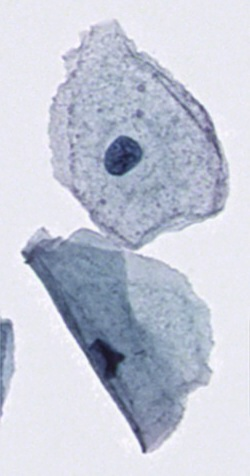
ThinPrep urine specimen, Pap stain; focal planes merged into one sharp picture.
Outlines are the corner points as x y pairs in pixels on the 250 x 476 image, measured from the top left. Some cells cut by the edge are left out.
Superficial squamous epithelial cell at [109 20 86 30 78 47 65 55 69 73 55 92 51 103 47 136 51 150 51 168 56 180 80 201 90 214 91 222 113 244 124 250 135 251 164 232 175 232 220 214 229 197 229 168 213 122 203 106 171 73 139 51 126 37 117 21]
Superficial squamous epithelial cell at [41 228 31 236 23 248 23 260 47 289 60 316 89 358 94 372 136 434 141 448 146 452 157 450 182 420 188 396 209 383 213 377 209 366 213 332 207 304 198 297 182 273 161 260 128 252 113 238 107 238 88 228 82 228 68 238 57 238]
In this view: 2 superficial squamous cells.